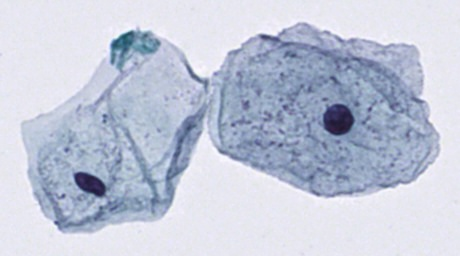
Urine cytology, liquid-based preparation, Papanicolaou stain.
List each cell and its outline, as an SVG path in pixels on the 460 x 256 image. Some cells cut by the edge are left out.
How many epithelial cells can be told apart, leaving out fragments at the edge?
Cells identified: 2 superficial squamous cells.
Superficial squamous epithelial cell at d="M212 78L214 101L208 114V131L216 148L236 162H242L252 169L280 178L317 196H366L410 183L430 166L440 150L438 132L432 128L429 120L430 108L421 99L424 76L418 52L412 44L384 46L362 38L342 40L310 24H298L278 36L258 34L225 57L220 70Z"
Superficial squamous epithelial cell at d="M151 32L132 30L118 36L111 45L106 60L97 67L92 80L60 108L24 121L20 128L28 154V177L32 192L42 212L64 233L92 234L112 224L152 222L161 219L174 200L180 176L189 164L204 124L215 108L216 91L212 80L193 71L180 48Z"